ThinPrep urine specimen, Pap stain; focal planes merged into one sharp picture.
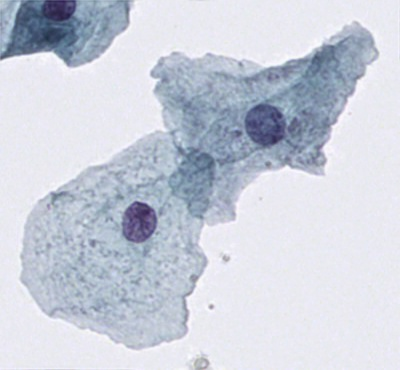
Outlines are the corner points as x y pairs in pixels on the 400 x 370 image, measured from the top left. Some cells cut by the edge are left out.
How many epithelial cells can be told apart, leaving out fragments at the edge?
Cells identified: 3 superficial squamous cells.
1. Superficial squamous epithelial cell: [54 1 24 2 2 40 1 49]
2. Superficial squamous epithelial cell: [361 24 350 23 307 56 280 67 261 67 251 61 238 61 222 55 205 55 190 59 182 53 170 53 154 65 152 79 155 81 156 96 162 107 162 121 182 153 172 185 194 214 211 224 232 221 236 216 236 200 241 191 256 175 266 171 294 167 314 175 323 173 326 155 322 149 330 139 332 125 353 94 356 83 377 57 378 50 374 39]
3. Superficial squamous epithelial cell: [164 131 144 136 108 162 86 168 76 179 42 197 26 220 22 241 21 281 48 316 72 323 80 329 103 333 118 344 131 349 149 349 166 341 179 341 186 337 190 317 186 299 208 263 199 247 198 239 212 202 216 171 214 159 208 151 184 149 174 135]